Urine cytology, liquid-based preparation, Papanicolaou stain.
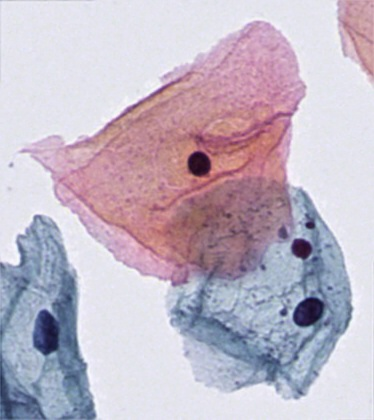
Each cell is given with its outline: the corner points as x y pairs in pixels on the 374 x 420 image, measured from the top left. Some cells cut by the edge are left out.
Superficial squamous epithelial cell at [268 23 251 22 221 38 214 47 191 63 169 71 163 77 159 90 123 110 95 136 80 138 69 144 59 138 47 138 31 146 31 156 53 178 55 198 73 210 89 234 127 267 145 276 161 278 173 284 185 284 194 278 233 280 253 270 268 247 286 236 291 221 287 192 287 161 293 134 291 119 299 102 305 97 307 86 299 75 295 52 284 36]
Superficial squamous epithelial cell at [227 178 185 201 171 221 169 245 175 264 169 277 171 286 165 295 169 319 174 329 183 336 185 357 193 368 196 380 219 392 235 392 253 384 271 384 283 399 298 400 306 395 316 382 322 366 351 320 351 286 343 254 336 238 303 189 261 176]
Superficial squamous epithelial cell at [38 215 17 238 19 262 3 267 1 365 5 382 1 416 21 419 92 418 95 408 89 391 87 366 77 343 77 274 69 263 57 224 43 214]
In this view: 3 superficial squamous cells.